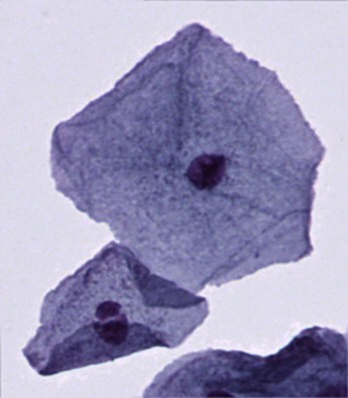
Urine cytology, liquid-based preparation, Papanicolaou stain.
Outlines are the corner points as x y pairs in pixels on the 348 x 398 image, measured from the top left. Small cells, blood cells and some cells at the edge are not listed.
- [192 23 180 29 168 43 149 52 120 79 112 91 55 127 50 140 50 171 60 192 88 217 110 227 114 237 128 247 142 276 188 293 200 293 210 285 234 281 268 265 300 261 311 253 310 221 314 205 314 183 320 161 326 151 305 121 300 107 274 72 238 53 225 40 201 24]: superficial squamous cell
- [208 303 200 296 150 271 126 245 114 241 76 273 68 275 45 297 40 311 40 328 25 346 24 357 40 375 53 375 66 369 106 363 150 347 174 349 203 322 208 314]: superficial squamous cell
Cells identified: 2 superficial squamous cells.